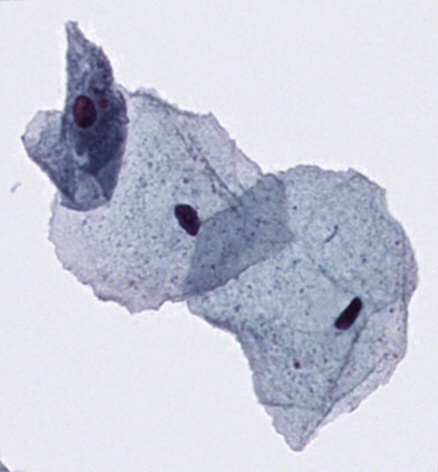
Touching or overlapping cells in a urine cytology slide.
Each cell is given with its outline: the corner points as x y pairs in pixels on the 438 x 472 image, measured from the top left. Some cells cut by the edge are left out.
- [69 21 64 110 53 117 34 118 23 134 23 145 33 160 55 182 59 198 64 205 74 210 90 210 106 203 119 184 129 135 127 94 115 84 113 70 105 52 93 44 75 22]: superficial squamous epithelial cell
- [151 88 141 88 127 94 121 108 107 113 93 126 69 127 69 136 83 167 82 173 76 181 65 188 59 188 59 193 51 204 51 216 47 225 47 236 62 266 90 287 98 299 117 302 131 312 153 310 171 300 204 295 229 282 251 264 279 252 291 236 287 190 280 174 263 173 251 158 239 150 216 117 208 112 187 112 175 107]: superficial squamous epithelial cell
- [351 168 333 172 311 164 301 164 282 174 263 176 230 207 215 214 202 227 195 242 187 275 187 307 199 318 217 329 231 333 239 340 251 366 253 392 273 420 277 432 297 452 303 450 323 426 353 411 376 389 381 388 392 377 407 350 409 300 419 282 415 253 402 225 390 214 387 195 381 186]: superficial squamous epithelial cell
In this view: 3 superficial squamous cells.